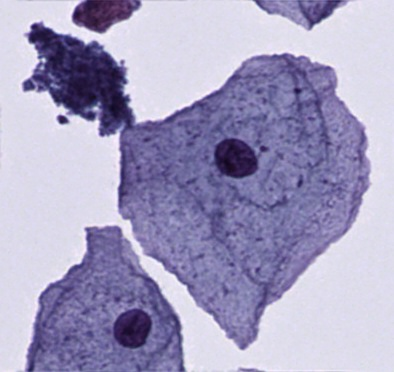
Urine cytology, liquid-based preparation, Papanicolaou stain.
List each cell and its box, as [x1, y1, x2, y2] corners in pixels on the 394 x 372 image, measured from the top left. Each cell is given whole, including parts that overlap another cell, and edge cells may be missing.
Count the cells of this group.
In this view: 2 superficial squamous cells.
1. Superficial squamous cell: [117, 54, 371, 348]
2. Superficial squamous cell: [25, 226, 185, 372]